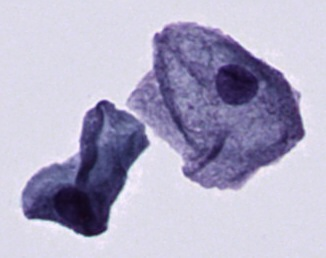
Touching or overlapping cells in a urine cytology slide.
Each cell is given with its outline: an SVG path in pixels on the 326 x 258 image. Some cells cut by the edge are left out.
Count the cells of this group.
2 superficial squamous cells.
- d="M170 23L154 37L153 69L129 95L127 106L147 127L182 155L181 171L187 179L211 189H239L254 172L277 162L305 135L299 111V91L277 69L253 57L240 44L214 27L190 21Z": superficial squamous cell
- d="M141 121L129 112L117 109L111 101L99 102L91 107L83 118L79 153L67 161L39 169L27 181L21 195L23 215L33 221L59 223L85 237L103 234L109 224L111 205L124 187L131 165L149 143Z": superficial squamous cell